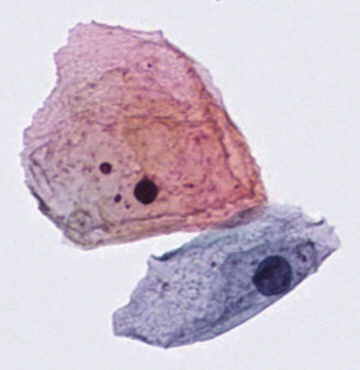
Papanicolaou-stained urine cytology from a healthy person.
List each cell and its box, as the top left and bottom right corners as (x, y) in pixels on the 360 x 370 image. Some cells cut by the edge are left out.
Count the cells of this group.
Cells identified: 2 superficial squamous cells.
1. Superficial squamous cell: (22, 23), (268, 249)
2. Superficial squamous cell: (112, 203), (341, 349)